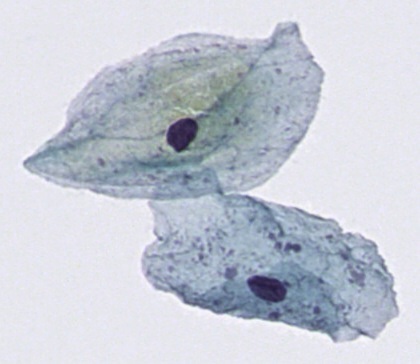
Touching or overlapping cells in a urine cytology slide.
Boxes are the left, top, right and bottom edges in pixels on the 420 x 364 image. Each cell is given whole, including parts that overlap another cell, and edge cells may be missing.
- left=24, top=22, right=324, bottom=200: superficial squamous cell
- left=142, top=168, right=399, bottom=343: superficial squamous cell
Cells identified: 2 superficial squamous cells.